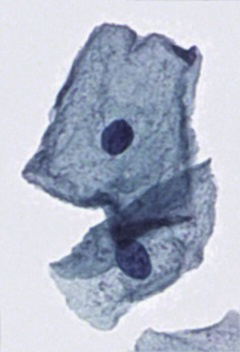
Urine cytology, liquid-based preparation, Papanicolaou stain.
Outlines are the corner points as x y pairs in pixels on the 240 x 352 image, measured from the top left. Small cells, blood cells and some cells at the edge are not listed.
- [106 23 91 32 87 43 78 52 70 75 50 110 50 126 22 175 32 185 63 202 82 208 99 208 118 228 121 239 134 240 173 221 190 197 196 178 198 142 192 128 192 116 196 108 196 82 202 68 202 56 196 47 179 46 164 34 155 32 141 38 129 26]: superficial squamous epithelial cell
- [210 163 200 162 150 188 107 221 90 228 68 256 51 264 50 274 75 315 96 329 108 332 132 305 164 292 184 272 201 265 204 246 214 228 218 196]: superficial squamous epithelial cell
In this view: 2 superficial squamous cells.